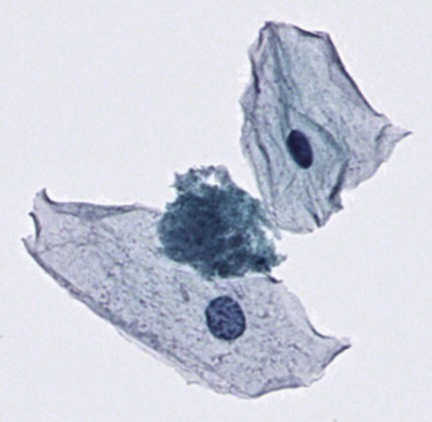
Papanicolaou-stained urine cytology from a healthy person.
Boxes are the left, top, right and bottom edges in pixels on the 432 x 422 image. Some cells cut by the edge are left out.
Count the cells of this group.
In this view: 2 superficial squamous cells.
Superficial squamous cells: left=240, top=21, right=406, bottom=235; left=26, top=183, right=350, bottom=399